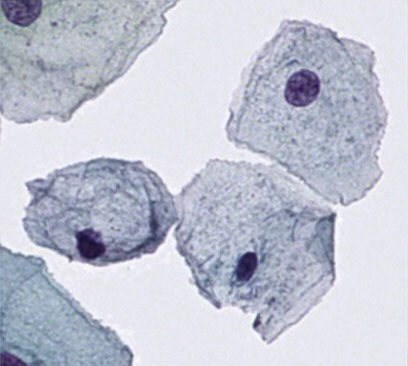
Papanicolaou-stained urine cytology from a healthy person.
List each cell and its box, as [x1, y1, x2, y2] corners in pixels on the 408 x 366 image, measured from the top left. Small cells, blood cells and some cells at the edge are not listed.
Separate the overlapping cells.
3 superficial squamous cells.
Superficial squamous cell at [226, 19, 388, 205]
Superficial squamous cell at [22, 157, 180, 267]
Superficial squamous cell at [174, 159, 336, 343]